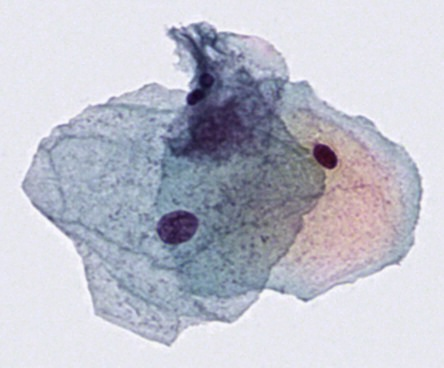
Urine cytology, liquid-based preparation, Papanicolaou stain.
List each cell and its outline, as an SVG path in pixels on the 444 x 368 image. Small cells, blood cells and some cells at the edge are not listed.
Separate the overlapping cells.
Cells identified: 2 superficial squamous cells.
1. Superficial squamous epithelial cell: d="M264 94H257L248 104H196L182 90L149 84L113 98L110 102L86 108L82 114L56 127L40 141L22 183V190L30 202L77 246L84 264L94 312L102 319L129 329L143 338L172 346L182 330L188 326L204 322L236 321L268 286L272 269L292 246L304 222V216L318 199L322 190V170L308 148L292 136L279 116L273 100Z"
2. Superficial squamous epithelial cell: d="M414 161L400 144L382 136L367 117L341 113L320 99L305 81L263 82L252 99L240 106L232 123L215 125L203 132L174 139L170 143V156L165 168L166 189L175 204L188 211L194 221L192 236L176 258L177 276L186 286L195 290H224L241 284H259L276 293L288 294L307 302L335 286L350 284L365 276H372L386 266L402 262L414 244L416 225L420 220L422 180Z"